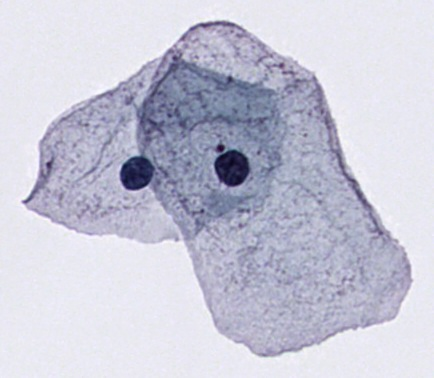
Papanicolaou-stained urine cytology from a healthy person.
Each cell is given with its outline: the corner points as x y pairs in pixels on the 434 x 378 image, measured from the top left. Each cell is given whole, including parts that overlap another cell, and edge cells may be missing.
- [287 130 275 104 266 92 217 73 185 65 179 61 176 50 169 50 161 59 153 60 137 75 115 89 81 101 48 126 39 143 39 179 30 196 25 199 25 205 33 212 63 227 89 235 118 235 144 243 160 243 178 237 188 239 216 219 255 211 270 201 285 167]: superficial squamous epithelial cell
- [190 28 165 54 164 73 141 101 137 121 137 143 143 157 153 166 155 196 185 240 195 275 218 331 228 339 245 344 257 356 276 357 281 353 298 351 323 342 339 331 359 329 392 320 399 311 399 305 411 283 409 259 382 225 377 211 367 201 363 189 349 169 340 145 337 125 316 77 294 60 275 53 235 23 210 21]: superficial squamous epithelial cell
In this view: 2 superficial squamous cells.